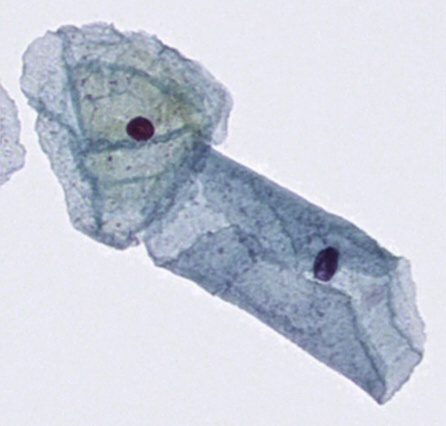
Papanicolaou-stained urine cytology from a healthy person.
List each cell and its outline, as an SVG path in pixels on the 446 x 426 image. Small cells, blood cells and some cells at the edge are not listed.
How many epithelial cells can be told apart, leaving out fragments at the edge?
In this view: 2 superficial squamous cells.
1. Superficial squamous epithelial cell: d="M65 25L34 40L27 47L23 57L21 91L37 114V141L63 185L67 213L73 227L104 245L115 249H128L165 225L191 197L207 153L211 147L219 146L227 138V121L233 105L232 97L206 68L148 33H121L104 21H93L81 27Z"
2. Superficial squamous epithelial cell: d="M179 148L147 192L143 242L151 261L162 269L195 282L210 294L243 308L328 367L352 380L378 402L387 403L407 383L425 355V325L417 311V289L411 277L410 263L389 253L351 221L275 185L249 167L217 153L205 141H190Z"